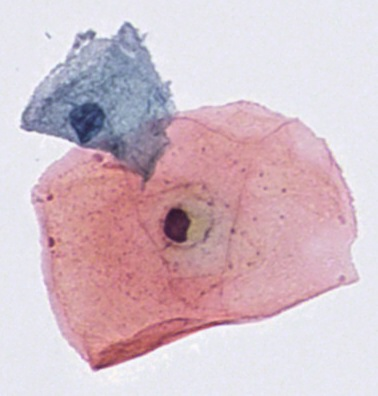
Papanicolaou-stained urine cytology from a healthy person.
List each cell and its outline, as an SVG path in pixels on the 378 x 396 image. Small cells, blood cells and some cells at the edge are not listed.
1. Superficial squamous cell: d="M79 34L66 60L40 83L30 98L27 108L23 110L21 128L27 132L69 140L85 150L111 154L129 170L143 176H151L168 147L169 127L177 112L171 86L157 76L143 38L133 24L122 25L113 38H101L88 32Z"
2. Superficial squamous cell: d="M327 142L296 118L281 115L260 104L238 100L225 106H207L187 112L171 111L153 116L127 134L109 138L96 146H77L47 166L31 190V201L39 222L41 271L51 310L63 338L93 369L104 370L121 362L134 360L199 330L223 324L261 322L329 290L356 283L359 274L351 258V249L359 232L355 203L343 170Z"
In this view: 2 superficial squamous cells.